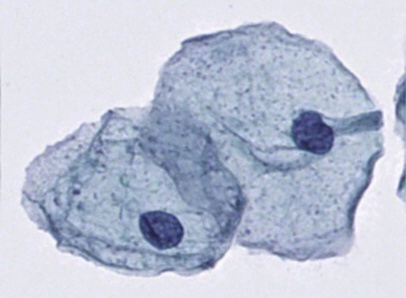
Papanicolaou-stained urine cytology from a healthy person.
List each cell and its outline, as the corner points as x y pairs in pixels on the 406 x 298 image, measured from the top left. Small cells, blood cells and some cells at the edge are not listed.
1. Superficial squamous cell: [185 40 179 51 161 67 155 97 143 109 139 146 144 154 169 175 183 201 195 209 211 214 229 231 237 246 254 253 268 253 293 261 330 259 348 254 355 241 357 205 373 178 375 163 385 150 381 135 384 116 375 107 371 95 326 44 290 33 275 21 247 23 231 31 197 35]
2. Superficial squamous cell: [29 164 25 172 21 205 32 222 51 234 63 253 85 258 99 267 121 275 155 277 165 273 177 273 194 277 210 270 219 263 232 245 247 206 247 199 237 175 226 165 211 135 194 116 171 101 156 99 146 107 111 109 98 122 83 124 67 139 45 149]
In this view: 2 superficial squamous cells.